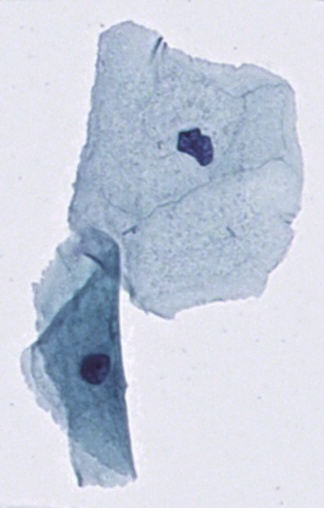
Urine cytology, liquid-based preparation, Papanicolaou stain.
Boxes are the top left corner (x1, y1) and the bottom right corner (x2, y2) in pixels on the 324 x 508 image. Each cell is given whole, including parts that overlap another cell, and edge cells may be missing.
Superficial squamous epithelial cell at x1=68, y1=22, x2=304, y2=318
Superficial squamous epithelial cell at x1=20, y1=230, x2=136, y2=488
2 superficial squamous cells.